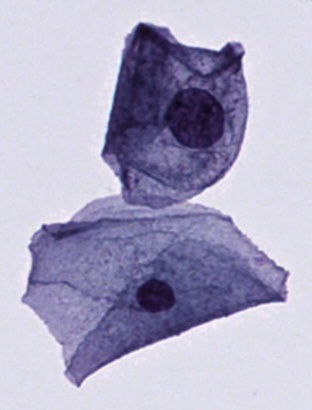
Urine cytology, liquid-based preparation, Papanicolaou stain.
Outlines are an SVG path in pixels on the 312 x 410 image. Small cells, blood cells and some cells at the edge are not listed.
Superficial squamous cell at d="M139 23L124 42L118 87L101 156L104 163L119 177L122 195L129 204L164 209L176 201L190 199L227 174L236 161L242 147L248 118V91L242 69L244 49L240 43L234 41L218 51L185 47L174 39L166 27Z"
Superficial squamous cell at d="M289 271L268 257L243 234L228 212L145 192L118 193L94 198L70 219L51 223L33 233L30 248L35 256V266L24 299L39 314L52 338L61 345L65 356V380L80 389L87 379L113 363L213 320L242 314L261 305L286 304V281Z"
2 superficial squamous cells.